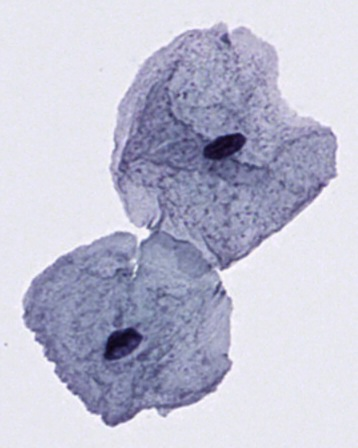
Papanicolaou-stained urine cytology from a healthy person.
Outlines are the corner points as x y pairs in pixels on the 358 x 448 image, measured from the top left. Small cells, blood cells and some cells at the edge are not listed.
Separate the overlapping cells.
In this view: 2 superficial squamous cells.
Superficial squamous cell at [219 22 208 30 185 31 171 44 157 50 144 63 117 109 111 177 125 206 125 212 135 226 149 228 152 233 171 239 197 262 223 270 245 257 264 239 294 219 337 174 337 141 333 132 315 120 297 116 281 98 277 88 275 48 259 40 243 26 231 30 227 24]
Superficial squamous cell at [187 242 165 234 154 234 142 242 133 232 115 232 54 261 31 282 25 293 23 324 34 334 47 360 54 364 59 380 83 400 86 409 100 416 107 426 119 426 146 408 153 408 165 416 175 408 193 404 216 389 233 365 229 354 233 302 217 272 208 265 200 251]